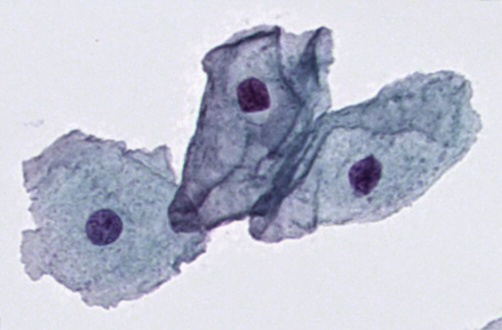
Papanicolaou-stained urine cytology from a healthy person.
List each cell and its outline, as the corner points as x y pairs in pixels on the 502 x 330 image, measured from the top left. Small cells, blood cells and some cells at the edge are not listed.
Superficial squamous cell at [329 28 320 27 307 33 292 34 275 25 258 25 237 32 229 41 206 54 201 65 205 69 207 83 195 135 187 147 183 163 181 188 171 211 174 226 180 229 195 225 212 231 221 225 247 217 268 220 279 211 281 202 305 171 319 137 321 118 333 105 327 85 327 75 333 64 333 35]
Superficial squamous cell at [468 80 454 71 412 73 386 85 371 100 337 109 317 118 296 156 279 172 273 184 253 205 249 215 250 235 264 243 280 243 285 239 300 239 310 235 319 227 376 223 415 203 440 176 465 157 483 126 479 113 471 107 473 89]
Superficial squamous cell at [71 131 47 147 41 155 23 164 23 183 31 199 29 209 35 227 25 230 21 237 21 259 28 277 41 279 45 275 51 275 65 288 78 292 86 304 110 309 122 301 145 296 176 277 185 264 205 252 209 237 199 213 201 193 194 187 180 185 171 165 170 149 166 145 155 149 133 149 119 139 103 139 83 131]
Cells identified: 3 superficial squamous cells.